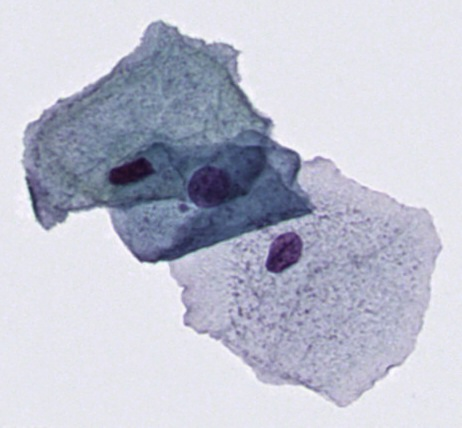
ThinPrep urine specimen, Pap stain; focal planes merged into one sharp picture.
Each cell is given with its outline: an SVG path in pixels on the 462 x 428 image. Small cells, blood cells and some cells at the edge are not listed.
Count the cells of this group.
In this view: 3 superficial squamous cells.
Superficial squamous epithelial cell at d="M235 47L224 40H201L168 22L155 19L145 28L137 47L110 72L88 87L72 91L39 111L23 129L26 176L40 231L58 227L75 211L95 212L125 198H133L139 202L169 200L186 203L223 197L232 189L282 187L268 163L275 149L271 127L273 119L256 107L242 91L243 71Z"
Superficial squamous epithelial cell at d="M299 154L279 145L268 134L259 130H248L223 142L159 138L116 165L105 208L116 232L136 259L146 264L170 262L244 232L275 226L308 211L309 197L297 184V174L301 168Z"
Superficial squamous epithelial cell at d="M316 156L305 160L291 176L273 168L267 169L247 187L225 194L204 208L195 210L176 234L169 270L181 287V299L185 304L183 322L190 329L223 342L266 384L305 386L335 406L345 408L389 371L403 364L415 348L431 298V276L435 260L441 252V241L428 211L399 204L391 196L363 187L345 177L329 158Z"